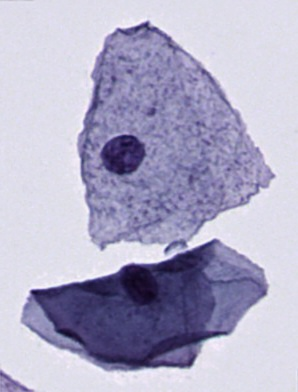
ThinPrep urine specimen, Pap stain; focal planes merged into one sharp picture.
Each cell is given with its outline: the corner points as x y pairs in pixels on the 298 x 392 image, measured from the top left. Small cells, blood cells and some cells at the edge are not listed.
1. Superficial squamous epithelial cell: [144 22 111 33 91 73 93 94 77 140 81 178 89 209 87 229 91 240 98 246 114 242 137 242 163 246 176 254 185 249 186 243 207 220 219 212 247 204 255 194 269 186 275 176 264 162 259 148 249 138 241 115 225 98 219 82 164 31]
2. Superficial squamous epithelial cell: [267 278 257 264 223 242 213 240 185 250 159 264 128 264 111 276 58 288 33 290 21 312 21 321 29 330 53 346 73 352 104 370 130 372 144 368 187 368 197 360 202 344 208 338 231 333 248 310 267 294]
2 superficial squamous cells.